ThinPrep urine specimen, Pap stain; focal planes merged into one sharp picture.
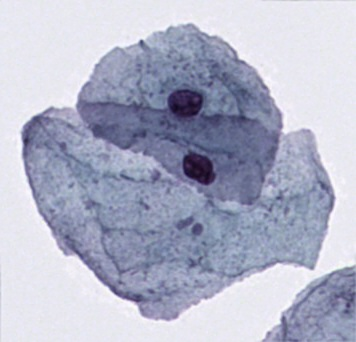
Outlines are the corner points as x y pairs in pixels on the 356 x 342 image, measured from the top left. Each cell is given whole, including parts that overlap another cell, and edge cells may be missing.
1. Superficial squamous epithelial cell: [100 59 76 101 77 113 97 137 126 151 147 154 212 201 252 203 258 199 264 178 272 167 280 145 282 115 256 71 242 61 224 39 207 35 196 26 184 23 153 33 136 45 117 47]
2. Superficial squamous epithelial cell: [22 128 22 160 34 203 48 223 59 247 66 255 80 257 101 282 120 298 134 302 147 319 172 321 181 316 188 307 209 299 244 277 272 265 286 263 312 271 318 263 336 199 328 173 320 161 316 139 308 129 282 136 253 119 223 115 203 117 188 126 178 127 162 113 151 109 94 98 79 100 74 109 46 109]
Cells identified: 2 superficial squamous cells.